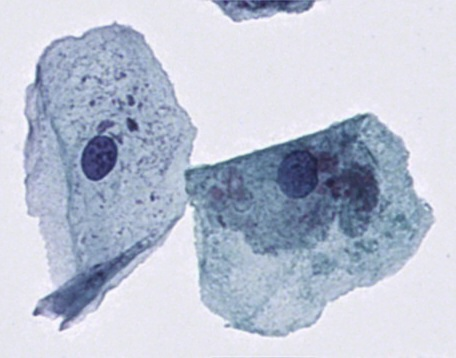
Touching or overlapping cells in a urine cytology slide.
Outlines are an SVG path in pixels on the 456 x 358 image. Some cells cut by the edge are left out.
1. Superficial squamous epithelial cell: d="M132 27L105 25L95 27L81 37L56 39L40 56L36 67V79L27 88L24 96V113L30 125L24 145L26 209L40 221V231L48 252L50 277L56 285V290L36 305L34 313L66 319L71 316L83 317L100 305L107 291L130 275L166 241L188 203L186 178L192 144L196 139V128L187 113L176 103L171 81L145 39Z"
2. Superficial squamous epithelial cell: d="M372 114H358L312 135L216 164L191 167L186 171L184 185L188 201L192 205L200 299L206 307L220 315L234 329L266 337H285L294 331L310 327L318 321L329 302L354 288L370 287L394 275L419 249L424 235L434 225V209L414 190L408 170L407 147L398 135L383 126Z"
2 superficial squamous cells.